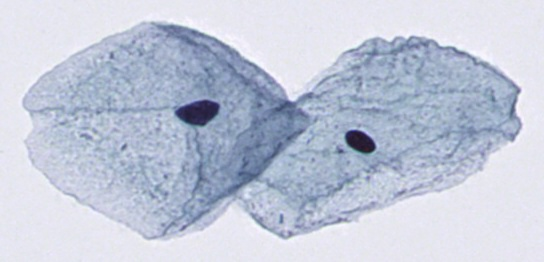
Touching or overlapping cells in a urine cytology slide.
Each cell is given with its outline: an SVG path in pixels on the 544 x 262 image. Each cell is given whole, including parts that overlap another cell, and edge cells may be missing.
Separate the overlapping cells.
In this view: 2 superficial squamous cells.
- d="M519 86L494 65L460 49L440 47L427 37H400L390 41L373 38L339 56L332 66L323 70L312 81L310 89L298 101H286L261 112L232 144L222 162V175L238 194V205L260 227L283 239H291L296 235L318 231L338 223H350L360 219L362 215L398 201L453 188L482 169L493 152L510 143L521 131L522 123L514 109L520 94Z": superficial squamous epithelial cell
- d="M144 21L74 54L38 79L26 93L22 103L30 111L34 127L26 139V149L33 166L62 193L118 223H124L147 239H175L202 231L214 223L226 211L234 197L246 185L254 183L271 166L272 161L295 142L303 131L307 118L300 106L288 100L284 90L265 70L220 40L190 27L162 21Z": superficial squamous epithelial cell